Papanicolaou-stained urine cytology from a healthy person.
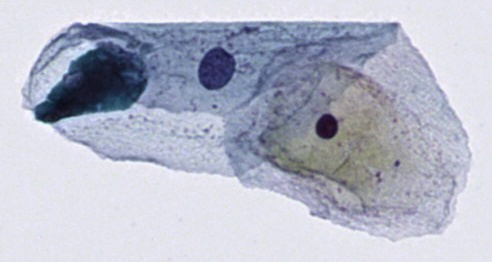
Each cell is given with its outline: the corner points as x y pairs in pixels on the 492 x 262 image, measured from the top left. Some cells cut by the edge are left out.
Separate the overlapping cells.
In this view: 2 superficial squamous cells.
- [21 107 57 128 67 141 87 147 101 160 136 160 185 173 238 177 278 156 296 141 306 139 320 115 328 111 332 103 340 99 358 80 367 60 395 44 398 38 398 24 77 23 47 43 24 84]: superficial squamous cell
- [472 156 466 131 449 106 428 63 398 25 388 26 378 39 348 31 332 39 307 41 280 52 267 64 262 81 251 98 228 111 222 140 232 172 238 175 244 186 281 193 304 204 319 219 392 241 436 235 446 231 454 219 456 195 466 185]: superficial squamous cell